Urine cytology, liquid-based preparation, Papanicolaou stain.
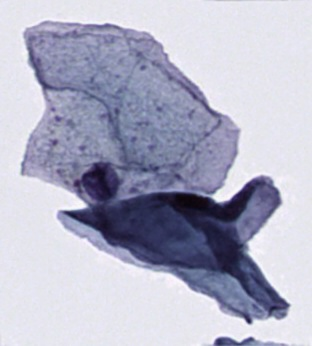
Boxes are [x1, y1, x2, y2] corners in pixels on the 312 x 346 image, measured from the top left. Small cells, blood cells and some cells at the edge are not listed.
1. Superficial squamous cell: [20, 21, 240, 207]
2. Superficial squamous cell: [56, 175, 290, 323]
2 superficial squamous cells.